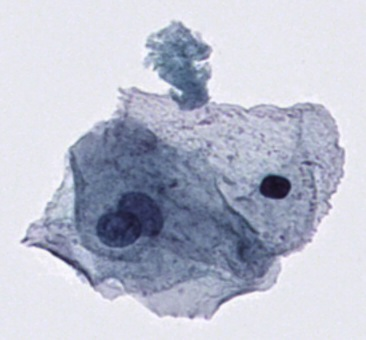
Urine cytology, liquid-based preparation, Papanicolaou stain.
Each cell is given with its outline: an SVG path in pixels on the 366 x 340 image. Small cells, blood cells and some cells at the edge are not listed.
1. Superficial squamous cell: d="M120 91L114 116L98 126L105 155L104 168L87 183L85 190L88 206L102 237L111 242L155 240L199 260L215 264H248L261 258L289 256L303 250L313 239L321 221L331 209V198L343 176L345 152L339 144L337 124L325 108L319 104L304 102L287 108L259 104L245 110L233 104H216L206 94H154L137 88H125Z"
2. Superficial squamous cell: d="M23 239L25 245L48 250L73 267L107 299L115 300L124 294H130L152 313L164 317L209 320L229 299L250 292L269 290L281 272L278 257L264 247L250 225L227 206L209 164L195 155L163 144L147 126L130 118H113L100 122L69 148L64 181L47 205L45 214L31 224Z"
In this view: 2 superficial squamous cells.